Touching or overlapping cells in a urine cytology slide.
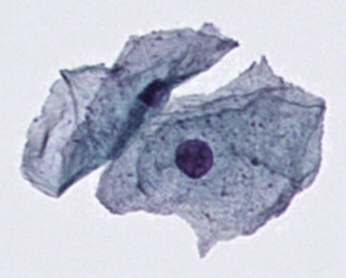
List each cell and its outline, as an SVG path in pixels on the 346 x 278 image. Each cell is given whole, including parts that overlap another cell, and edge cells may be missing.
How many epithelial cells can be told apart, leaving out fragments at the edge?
In this view: 2 superficial squamous cells.
- d="M237 43L217 26L207 23L176 30L138 33L122 45L114 65L74 67L56 71V80L51 92L43 102L39 116L28 129L21 163L23 182L37 194L59 200L76 181L123 156L134 144L144 125L168 107V97L174 89L219 65L239 48Z": superficial squamous cell
- d="M327 103L317 95H311L275 75L264 57L208 97L187 93L157 107L143 99L138 100L119 125L107 164L101 172L97 199L115 215L131 211L179 215L192 227L197 236V251L203 257L217 241L255 233L267 221L279 217L298 192L313 185L321 169L323 119Z": superficial squamous cell